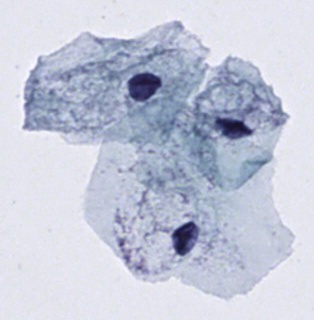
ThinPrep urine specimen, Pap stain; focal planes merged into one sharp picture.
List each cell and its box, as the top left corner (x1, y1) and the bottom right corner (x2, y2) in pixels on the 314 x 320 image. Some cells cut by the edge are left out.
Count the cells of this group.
3 superficial squamous cells.
1. Superficial squamous epithelial cell: x1=23, y1=22, x2=209, y2=146
2. Superficial squamous epithelial cell: x1=122, y1=55, x2=288, y2=196
3. Superficial squamous epithelial cell: x1=83, y1=102, x2=295, y2=298